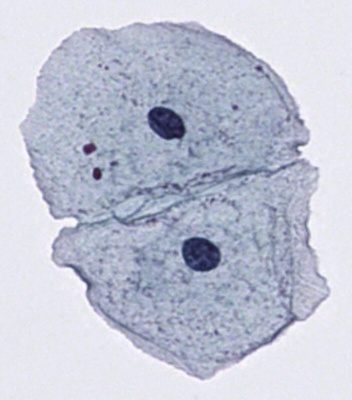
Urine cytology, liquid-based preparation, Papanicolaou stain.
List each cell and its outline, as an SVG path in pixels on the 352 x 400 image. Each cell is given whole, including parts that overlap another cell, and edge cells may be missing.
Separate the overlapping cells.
Cells identified: 2 superficial squamous cells.
Superficial squamous epithelial cell at d="M310 134L284 80L272 68L241 46L195 22L137 23L118 30L84 28L74 32L51 53L36 81V100L20 128L26 142L34 180L52 216L76 218L81 222L116 220L123 224H139L181 202L199 198L232 178L280 170L300 160V150L309 142Z"
Superficial squamous epithelial cell at d="M319 172L309 162L298 158L276 168L234 170L203 176L181 194L170 190L148 192L136 198L132 207L118 218L80 222L61 231L52 245V260L56 265L73 271L86 284V300L106 324L126 336L134 346L154 359L175 366L192 377L208 380L216 372L274 341L295 322L308 319L330 296V286L320 272L316 250L309 244L310 198L318 186Z"